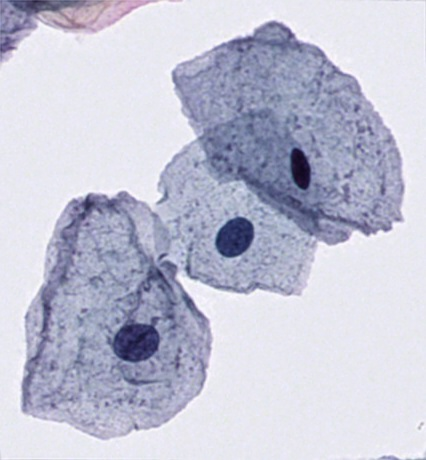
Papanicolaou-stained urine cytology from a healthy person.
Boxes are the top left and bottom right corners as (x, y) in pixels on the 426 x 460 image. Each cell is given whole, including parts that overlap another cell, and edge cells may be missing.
1. Superficial squamous epithelial cell: (171, 20), (405, 244)
2. Superficial squamous epithelial cell: (153, 112), (321, 296)
3. Superficial squamous epithelial cell: (21, 192), (211, 440)
In this view: 3 superficial squamous cells.